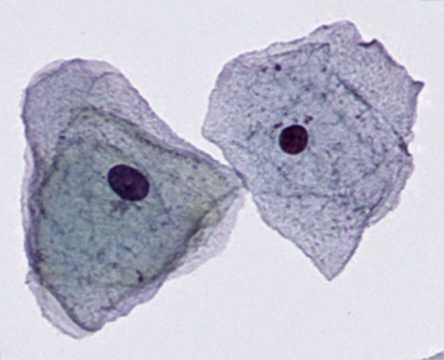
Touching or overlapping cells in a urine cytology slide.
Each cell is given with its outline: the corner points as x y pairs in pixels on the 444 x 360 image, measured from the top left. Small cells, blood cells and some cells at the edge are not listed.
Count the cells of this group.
In this view: 2 superficial squamous cells.
- [347 20 320 26 305 38 277 42 264 50 241 54 230 61 216 78 202 124 203 138 221 149 227 163 237 171 252 194 260 218 272 230 299 247 313 261 322 276 329 280 340 275 349 263 364 231 392 212 400 201 404 184 414 170 414 162 408 148 416 121 416 99 424 87 422 82 412 79 406 68 392 58 382 42 363 40 355 25]: superficial squamous epithelial cell
- [72 58 51 62 37 71 22 98 22 120 26 138 22 225 24 250 30 263 26 282 35 294 40 312 63 334 73 338 86 338 106 323 122 318 140 302 152 298 168 279 190 273 223 251 228 244 238 213 246 202 248 188 244 178 235 170 198 149 166 126 112 64 101 60]: superficial squamous epithelial cell